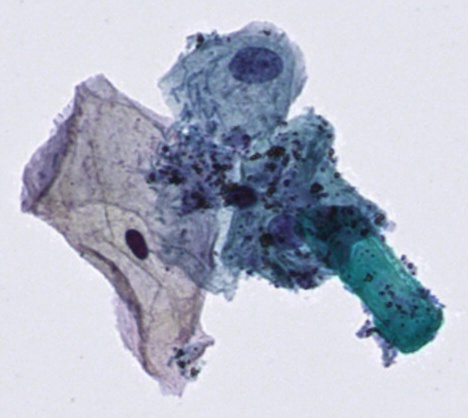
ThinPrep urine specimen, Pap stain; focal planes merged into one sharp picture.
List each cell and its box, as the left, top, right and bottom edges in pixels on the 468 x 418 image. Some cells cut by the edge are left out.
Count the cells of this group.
In this view: 4 superficial squamous cells.
Superficial squamous cells: left=158, top=21, right=307, bottom=153; left=153, top=118, right=290, bottom=300; left=224, top=115, right=391, bottom=294; left=21, top=74, right=220, bottom=396